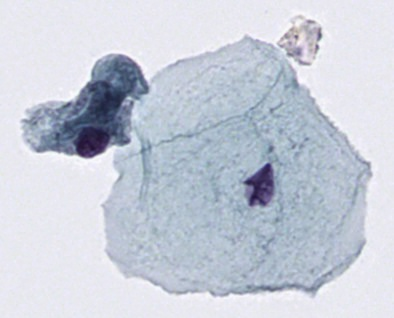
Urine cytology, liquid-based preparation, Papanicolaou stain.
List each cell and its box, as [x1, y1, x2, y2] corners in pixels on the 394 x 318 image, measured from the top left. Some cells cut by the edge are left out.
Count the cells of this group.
Cells identified: 2 superficial squamous cells.
Superficial squamous epithelial cell at [21, 53, 147, 159]
Superficial squamous epithelial cell at [103, 37, 373, 297]